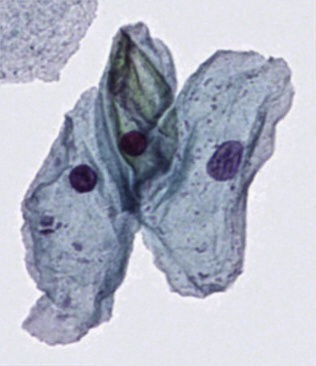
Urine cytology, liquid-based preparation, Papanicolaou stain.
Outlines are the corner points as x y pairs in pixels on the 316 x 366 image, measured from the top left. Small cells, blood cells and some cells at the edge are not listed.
- [132 19 120 27 104 58 96 89 95 129 97 151 106 175 120 194 135 205 160 190 177 163 178 94 173 49 156 39 146 22]: superficial squamous epithelial cell
- [279 57 270 59 257 51 218 50 195 70 171 108 148 129 146 162 144 167 134 174 128 186 128 205 140 217 142 242 150 252 154 265 165 275 169 288 180 296 208 297 220 293 231 286 244 269 248 241 250 183 260 167 273 155 276 149 276 128 294 99 294 86 288 63]: superficial squamous epithelial cell
- [97 89 86 90 64 117 58 137 22 201 22 243 26 249 26 269 42 292 23 321 22 329 47 345 72 345 81 340 89 330 109 320 114 295 126 274 136 232 142 221 132 169 117 145 124 128 123 109]: superficial squamous epithelial cell
In this view: 3 superficial squamous cells.